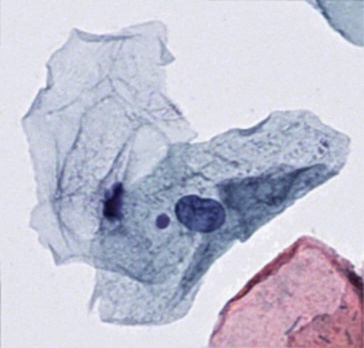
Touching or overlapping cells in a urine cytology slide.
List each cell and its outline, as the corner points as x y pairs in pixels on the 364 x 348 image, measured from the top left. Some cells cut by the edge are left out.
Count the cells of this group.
2 superficial squamous cells.
1. Superficial squamous cell: [73 29 59 51 49 60 45 86 39 88 33 102 21 117 21 125 38 175 38 203 32 212 31 222 34 230 40 234 43 247 51 250 54 260 60 264 79 262 92 270 118 273 150 284 162 283 181 264 197 237 194 196 187 179 187 150 197 133 192 124 179 113 165 91 165 67 175 61 166 47 165 26 162 23 141 23 117 32 97 35]
2. Superficial squamous cell: [349 138 328 128 307 110 280 110 272 112 258 125 222 132 208 142 177 142 165 151 147 173 130 184 111 187 104 194 101 226 88 250 88 262 98 270 92 305 101 320 116 326 164 326 183 317 193 304 206 272 218 256 234 242 250 237 305 193 341 171 350 152]